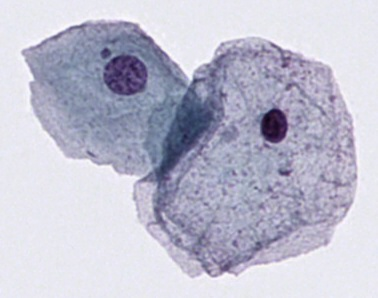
Touching or overlapping cells in a urine cytology slide.
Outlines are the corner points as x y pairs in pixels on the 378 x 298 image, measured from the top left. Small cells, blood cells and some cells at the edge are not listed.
1. Superficial squamous epithelial cell: [24 50 23 58 33 73 29 87 31 107 41 127 67 157 85 159 98 165 110 165 121 174 131 177 165 177 181 163 189 151 207 139 221 117 221 97 216 88 210 83 189 80 181 67 160 50 159 45 136 23 86 21 53 37 47 37]
2. Superficial squamous epithelial cell: [325 64 305 59 302 55 277 47 275 43 265 39 246 37 220 44 213 60 193 73 191 87 175 111 173 125 161 147 160 158 154 171 137 179 133 185 133 200 141 223 149 235 189 276 235 275 253 265 277 263 325 246 331 240 355 197 357 147 353 137 353 120 336 85 333 71]
In this view: 2 superficial squamous cells.